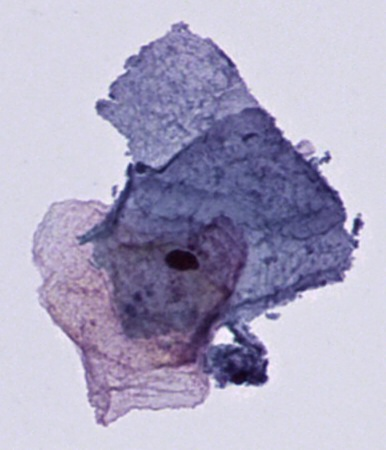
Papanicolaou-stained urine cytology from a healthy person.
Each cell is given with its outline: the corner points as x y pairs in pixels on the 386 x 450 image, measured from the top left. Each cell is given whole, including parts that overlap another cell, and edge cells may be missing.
Superficial squamous cell at [176 23 165 37 155 40 127 59 123 75 111 83 106 97 96 102 95 109 98 116 112 124 125 137 128 157 135 167 157 176 167 185 207 195 220 195 224 190 219 178 222 168 256 140 271 135 275 130 273 117 258 106 239 77 236 66 211 39 195 35 185 24]
Superficial squamous cell at [262 108 253 107 215 123 159 171 133 165 129 169 129 185 122 197 87 237 93 258 107 277 109 299 115 315 124 330 133 337 156 339 169 333 190 333 193 345 201 349 215 337 217 329 229 320 250 321 267 309 288 303 304 291 341 282 353 265 353 254 359 244 355 235 342 228 345 207 339 193 315 167 296 154 272 116]
Superficial squamous cell at [212 197 165 187 154 195 127 190 111 208 97 199 65 199 52 204 35 229 32 257 41 274 37 301 70 339 79 354 85 373 87 398 99 425 109 425 130 411 197 407 211 391 203 350 231 311 231 295 235 280 247 257 247 242 242 228 227 217]
3 superficial squamous cells.